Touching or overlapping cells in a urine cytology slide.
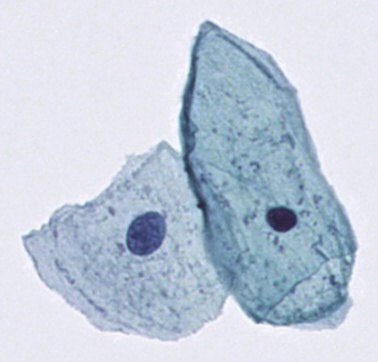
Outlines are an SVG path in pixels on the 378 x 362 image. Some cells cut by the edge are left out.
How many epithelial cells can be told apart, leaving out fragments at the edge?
2 superficial squamous cells.
Superficial squamous epithelial cell at d="M207 21L200 27L191 47V69L179 115L181 161L189 187L203 213L205 251L221 281L250 320L309 331L337 328L352 306L349 281L359 246L344 207L332 186L321 175L317 153L305 126L298 95L271 55Z"
Superficial squamous epithelial cell at d="M162 141L145 153L131 155L111 185L93 201L83 205L60 207L44 227L25 235L23 244L43 283L81 311L97 329L141 335L161 341H178L194 334L223 312L227 295L233 291L241 272V243L237 233V217L230 205L213 190L195 164L185 155H179L170 143Z"